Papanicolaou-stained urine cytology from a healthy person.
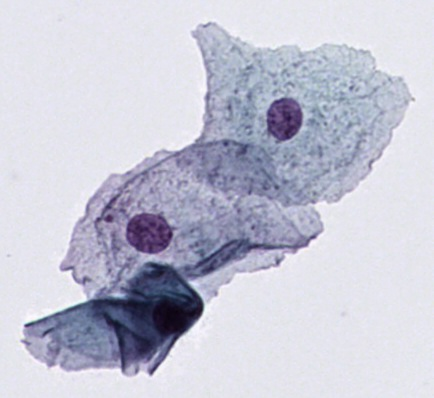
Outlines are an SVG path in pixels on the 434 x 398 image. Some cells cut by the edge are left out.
Superficial squamous cell at d="M194 28L192 36L199 43L207 75L203 132L198 141L184 149L180 156L185 165L219 195L233 199L259 197L275 201L283 207H306L338 201L369 175L372 165L385 151L393 129L401 123L411 102L406 83L376 68L375 57L363 49L343 45H322L307 53L294 45H283L277 49H257L231 36L218 24L203 23Z"
Superficial squamous cell at d="M323 223L312 204L295 198L284 186L267 155L241 141L203 137L179 151H156L131 171L108 176L97 193L89 199L85 215L76 223L61 267L72 274L84 292L93 299L125 297L133 301H153L158 297L181 292L191 283L202 300L209 301L235 274L277 266L289 254L307 247L320 235Z"
Superficial squamous cell at d="M205 304L174 268L166 263L152 261L137 271L127 296L95 297L69 309L29 321L23 328L21 337L25 349L35 359L51 367H58L63 371L117 369L127 377H135L143 371L149 373L156 370L169 349L200 319Z"
Cells identified: 3 superficial squamous cells.